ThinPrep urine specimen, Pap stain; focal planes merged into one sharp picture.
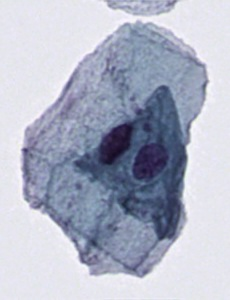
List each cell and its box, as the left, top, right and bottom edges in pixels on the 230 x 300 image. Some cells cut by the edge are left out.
Superficial squamous cells: left=22, top=21, right=209, bottom=278; left=74, top=83, right=187, bottom=241
In this view: 2 superficial squamous cells.